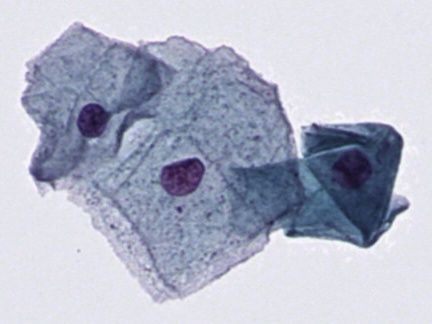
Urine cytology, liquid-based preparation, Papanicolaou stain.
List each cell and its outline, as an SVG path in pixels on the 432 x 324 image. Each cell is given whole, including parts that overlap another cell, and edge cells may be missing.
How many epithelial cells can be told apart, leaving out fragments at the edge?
Cells identified: 3 superficial squamous cells.
1. Superficial squamous epithelial cell: d="M153 55L140 46L114 40L82 22H76L28 62V85L22 92L20 102L40 130V142L33 152L28 170L41 193L51 194L56 190L69 189L76 180L90 175L115 157L127 130L134 122L156 119L158 100L166 82V73Z"
2. Superficial squamous epithelial cell: d="M180 36L162 42L144 43L136 48V58L124 80L122 94L108 120V126L93 139L66 188L69 199L88 212L96 230L107 238L118 258L126 264L140 286L158 302H171L188 297L219 279L240 262L258 254L268 244L271 232L282 228L296 212L304 196L293 128L284 114L276 86L252 70L245 59L230 47L221 46L210 50Z"
3. Superficial squamous epithelial cell: d="M228 169L251 193L283 237L347 242L372 249L409 206V199L398 192L396 187L402 140L396 128L391 125L304 124L301 126V150L298 154L263 165Z"